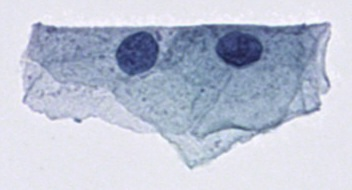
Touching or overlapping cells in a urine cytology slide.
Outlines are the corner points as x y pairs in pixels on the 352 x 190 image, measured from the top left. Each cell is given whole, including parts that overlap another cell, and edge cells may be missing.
1. Superficial squamous epithelial cell: [20 62 23 102 33 115 58 123 70 120 86 123 92 118 103 119 122 127 166 136 206 122 229 100 237 88 236 79 223 61 220 33 212 25 86 24 62 27 33 22 29 45]
2. Superficial squamous epithelial cell: [331 23 327 20 243 27 194 26 179 29 159 61 143 73 113 88 113 92 125 111 173 147 189 167 207 163 232 146 250 142 275 131 293 118 321 109 323 99 331 92 326 76 326 52 329 47]
Cells identified: 2 superficial squamous cells.